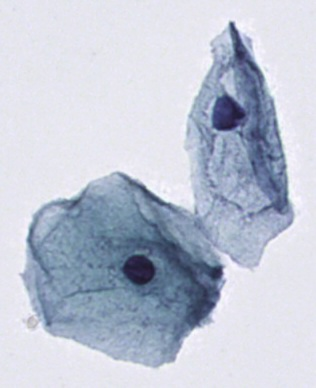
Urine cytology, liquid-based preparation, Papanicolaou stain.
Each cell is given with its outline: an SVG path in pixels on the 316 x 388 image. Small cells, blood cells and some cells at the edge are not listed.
1. Superficial squamous cell: d="M230 22L210 46L212 66L188 116L184 144L192 160V186L200 222L220 252L244 268H256L265 245L292 224L296 212L288 200V167L271 94L262 70L252 56V44Z"
2. Superficial squamous cell: d="M114 172L90 182L78 195L68 200H52L36 212L30 222L26 238V264L22 280L35 314L48 334L78 341L117 360L157 368L175 360L190 332L209 324L224 285V260L215 246L214 234L204 220L188 210L162 200L129 175Z"
2 superficial squamous cells.